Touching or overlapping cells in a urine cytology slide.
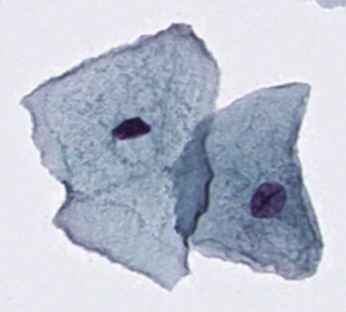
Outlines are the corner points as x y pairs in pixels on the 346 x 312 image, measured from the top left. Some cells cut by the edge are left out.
- [187 24 175 24 161 32 139 36 130 44 111 48 97 57 83 60 73 70 49 78 37 86 21 102 31 114 31 137 42 164 67 189 67 200 56 214 53 226 77 246 97 252 131 271 148 276 168 290 189 273 189 236 209 206 209 190 213 176 209 160 209 138 221 81 219 67 205 43]: superficial squamous cell
- [291 82 253 91 221 108 197 128 179 156 173 173 175 228 183 240 203 256 245 264 259 273 273 272 285 280 307 280 318 269 325 246 311 196 305 187 297 150 297 138 307 110 311 87 303 82]: superficial squamous cell
2 superficial squamous cells.